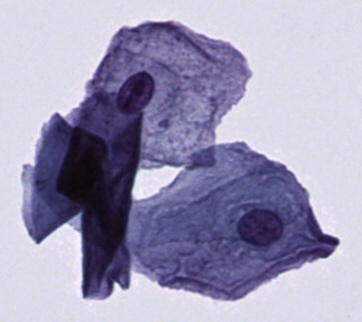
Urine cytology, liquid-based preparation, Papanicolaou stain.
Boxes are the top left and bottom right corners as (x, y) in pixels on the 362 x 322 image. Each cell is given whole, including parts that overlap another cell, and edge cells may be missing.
Superficial squamous cells: (77, 21), (251, 169); (124, 141), (339, 301)
Cells identified: 2 superficial squamous cells.